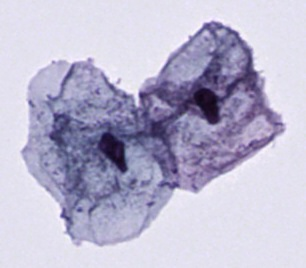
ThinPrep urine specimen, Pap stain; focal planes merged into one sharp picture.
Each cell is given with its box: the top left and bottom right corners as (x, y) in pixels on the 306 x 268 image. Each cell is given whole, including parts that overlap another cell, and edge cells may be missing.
Superficial squamous cells: (139, 22), (285, 194); (21, 60), (179, 246)
2 superficial squamous cells.